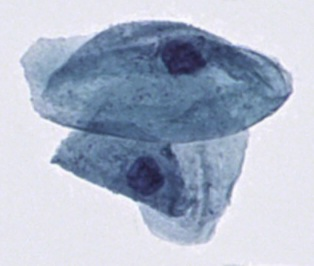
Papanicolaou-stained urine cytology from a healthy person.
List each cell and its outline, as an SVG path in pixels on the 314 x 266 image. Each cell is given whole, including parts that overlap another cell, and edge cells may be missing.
1. Superficial squamous epithelial cell: d="M22 58L23 70L31 88L32 105L39 115L49 121L99 135L163 141L217 139L243 131L269 117L286 102L293 91L290 72L272 57L247 47L233 45L203 29L177 21H129L114 25L89 39H41Z"
2. Superficial squamous epithelial cell: d="M249 137L246 130L238 126L220 105L212 101H198L186 105H133L95 116L85 127L65 137L52 160L55 165L82 179L138 202L141 205L145 223L159 238L182 245H200L212 237L218 220L231 202Z"
2 superficial squamous cells.